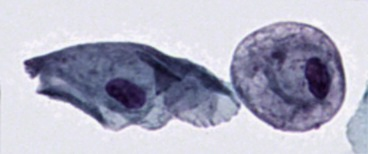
Papanicolaou-stained urine cytology from a healthy person.
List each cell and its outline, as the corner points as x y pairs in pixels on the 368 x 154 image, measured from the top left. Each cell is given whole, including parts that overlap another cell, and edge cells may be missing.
1. Superficial squamous cell: [281 21 256 30 240 41 234 51 230 79 237 95 258 119 274 129 303 133 324 126 340 111 346 97 344 64 336 44 321 29 304 23]
2. Superficial squamous cell: [24 62 27 73 38 78 36 87 41 95 69 103 113 131 130 125 157 131 170 119 180 119 189 125 206 129 222 125 240 109 236 93 223 79 194 62 164 55 141 43 84 43]
2 superficial squamous cells.